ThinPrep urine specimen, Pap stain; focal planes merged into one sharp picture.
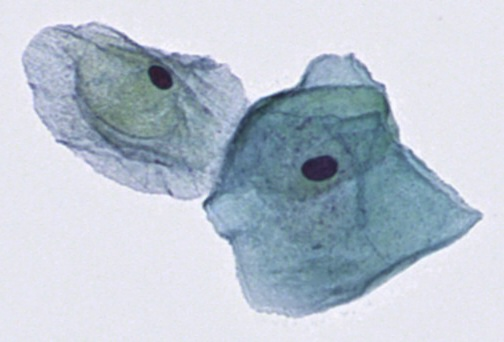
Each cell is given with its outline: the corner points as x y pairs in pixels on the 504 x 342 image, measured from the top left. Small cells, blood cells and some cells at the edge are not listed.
Superficial squamous cell at [26 48 23 61 33 93 34 110 41 125 55 140 69 148 83 162 120 187 131 192 166 194 183 201 196 201 209 194 227 194 240 189 262 163 262 152 268 142 268 130 263 116 248 104 243 81 240 78 237 80 236 72 218 65 208 57 172 56 140 47 124 35 93 23 83 24 75 29 61 24 52 25]
Superficial squamous cell at [352 52 346 56 322 54 310 60 295 87 270 92 256 99 248 107 232 137 213 193 203 205 208 214 208 222 231 246 238 284 252 311 259 315 272 313 288 320 311 320 340 305 361 299 376 284 455 243 483 217 469 207 458 191 447 185 417 158 407 144 399 140 388 87 375 82 368 69]
Cells identified: 2 superficial squamous cells.